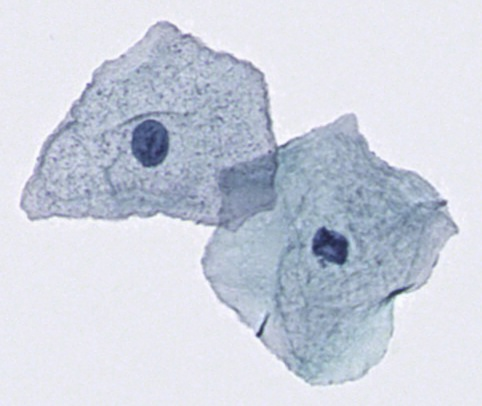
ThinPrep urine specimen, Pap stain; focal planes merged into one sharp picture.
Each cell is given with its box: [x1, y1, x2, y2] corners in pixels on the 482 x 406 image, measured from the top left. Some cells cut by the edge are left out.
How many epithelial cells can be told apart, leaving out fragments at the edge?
Cells identified: 2 superficial squamous cells.
- [21, 21, 281, 229]: superficial squamous epithelial cell
- [201, 113, 459, 385]: superficial squamous epithelial cell